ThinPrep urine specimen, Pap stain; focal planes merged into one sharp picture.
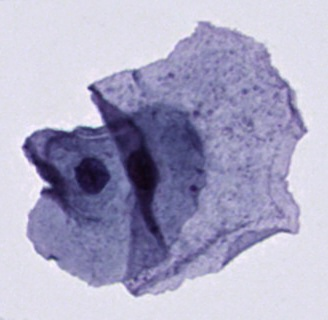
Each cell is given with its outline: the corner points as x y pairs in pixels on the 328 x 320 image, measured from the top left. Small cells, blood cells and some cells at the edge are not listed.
- [241 32 210 22 200 22 193 34 179 42 164 60 110 75 88 86 90 97 118 151 123 174 132 192 130 239 122 280 128 292 134 296 171 292 181 287 186 280 216 274 229 261 256 243 276 234 296 234 300 229 300 208 288 186 288 170 294 146 306 133 304 119 298 110 292 86 274 67 266 46]: superficial squamous cell
- [187 117 158 108 143 116 118 118 103 126 80 126 68 132 43 128 27 137 22 144 22 154 30 160 46 184 28 217 26 236 37 253 91 286 118 283 140 268 160 262 168 250 171 232 185 223 195 210 206 174 202 140 196 126]: superficial squamous cell
2 superficial squamous cells.